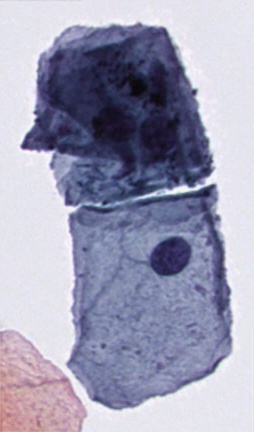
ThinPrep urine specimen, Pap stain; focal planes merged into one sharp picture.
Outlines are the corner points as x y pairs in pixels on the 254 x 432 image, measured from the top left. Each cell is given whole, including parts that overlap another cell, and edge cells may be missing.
Superficial squamous cell at [163 26 71 26 60 34 50 49 41 54 37 64 35 124 21 145 25 150 54 152 51 168 57 180 59 194 67 206 114 204 151 192 196 188 206 183 213 174 215 160 201 124 195 89 185 74 181 52]
Superficial squamous cell at [215 188 203 188 173 196 150 196 107 206 82 206 70 216 69 229 73 238 75 273 71 315 75 328 75 346 69 358 69 370 82 383 90 398 113 410 126 410 148 398 167 396 181 386 213 373 219 362 231 353 231 288 227 282 225 242 217 212 219 192]
Cells identified: 2 superficial squamous cells.